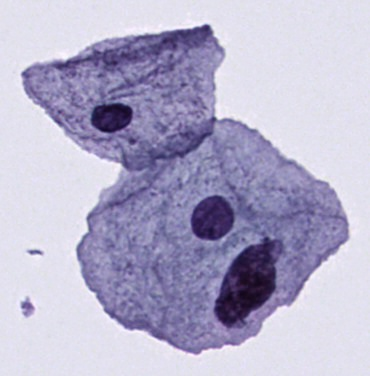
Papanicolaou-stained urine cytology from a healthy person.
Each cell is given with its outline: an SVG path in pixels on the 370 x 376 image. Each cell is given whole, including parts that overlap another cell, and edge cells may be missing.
1. Superficial squamous cell: d="M225 52L208 26L154 34L117 36L89 45L83 52L67 60H45L32 64L23 71L21 81L29 98L43 108L77 145L97 157L119 162L126 170L142 172L160 163L185 157L207 138L215 121L213 76L225 60Z"
2. Superficial squamous cell: d="M233 118L190 123L177 128L155 145L132 151L117 182L100 192L96 206L87 216L89 231L77 244V260L81 264L83 279L109 316L125 329L142 330L175 349L191 354L240 344L261 330L269 314L294 302L314 270L335 254L349 238V222L334 189L310 175L299 162L285 157L257 130Z"
2 superficial squamous cells.